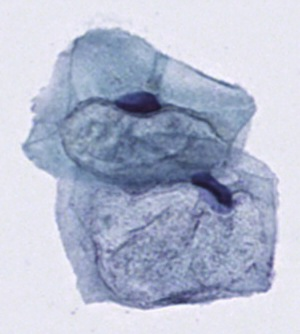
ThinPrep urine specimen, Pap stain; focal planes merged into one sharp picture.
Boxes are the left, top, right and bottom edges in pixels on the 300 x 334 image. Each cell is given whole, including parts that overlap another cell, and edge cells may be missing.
1. Superficial squamous epithelial cell: left=22, top=29, right=256, bottom=195
2. Superficial squamous epithelial cell: left=54, top=137, right=280, bottom=309
2 superficial squamous cells.